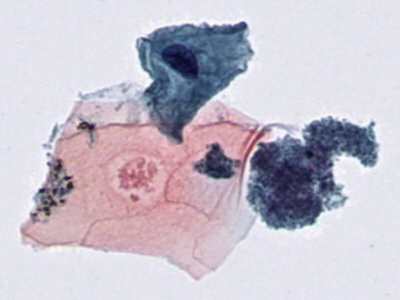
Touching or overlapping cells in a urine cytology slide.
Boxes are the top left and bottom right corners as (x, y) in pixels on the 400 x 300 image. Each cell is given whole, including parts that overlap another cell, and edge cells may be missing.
Superficial squamous cells: (136, 22), (252, 142); (20, 82), (260, 280)
In this view: 2 superficial squamous cells.